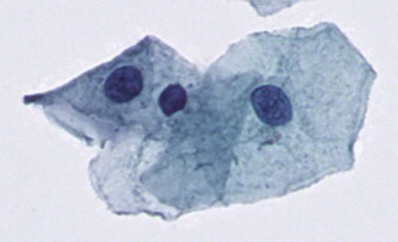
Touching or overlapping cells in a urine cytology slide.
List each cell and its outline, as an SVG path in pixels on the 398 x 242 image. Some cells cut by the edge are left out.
1. Superficial squamous epithelial cell: d="M376 72L341 29L331 22L324 21L308 28L291 27L255 32L230 46L226 54L208 69L184 108L172 119L167 144L159 158L144 171L141 187L153 199L183 213L213 205H241L283 196L305 189L333 173L345 172L355 165L353 145L363 127L369 91L376 81Z"
2. Superficial squamous epithelial cell: d="M25 96V106L42 109L52 125L73 136L82 145L97 150L88 176L97 199L105 202L112 214H148L151 217L160 216L167 223H173L192 212L224 209L230 205L226 186L231 173V163L238 164L237 147L248 117L253 112V98L262 86V76L258 72H249L221 80L205 67L180 56L161 38L148 36L122 54L64 85L45 93Z"
Cells identified: 2 superficial squamous cells.